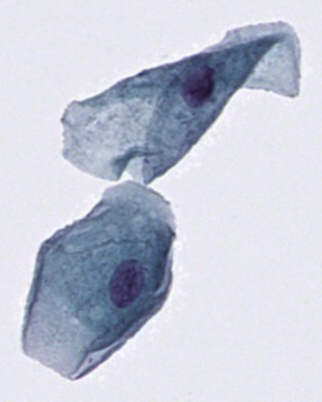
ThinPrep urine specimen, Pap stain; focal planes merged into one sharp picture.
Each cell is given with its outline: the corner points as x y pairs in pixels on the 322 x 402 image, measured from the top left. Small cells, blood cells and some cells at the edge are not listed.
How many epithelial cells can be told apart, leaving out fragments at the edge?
2 superficial squamous cells.
1. Superficial squamous cell: [297 33 291 25 281 21 239 27 229 31 223 40 201 53 135 74 115 83 95 97 73 101 61 117 63 157 84 172 108 181 128 175 144 185 153 183 197 143 211 127 231 95 241 87 273 91 289 99 299 96 301 44]
2. Superficial squamous cell: [139 183 125 181 111 186 87 217 58 230 37 252 35 272 25 306 21 348 32 359 65 379 76 381 107 361 161 311 171 291 173 245 177 237 173 209 163 195]